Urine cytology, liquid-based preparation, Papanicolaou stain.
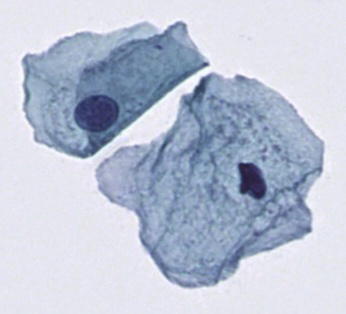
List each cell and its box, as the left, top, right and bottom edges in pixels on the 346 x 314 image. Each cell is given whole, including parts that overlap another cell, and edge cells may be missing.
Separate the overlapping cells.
Cells identified: 2 superficial squamous cells.
1. Superficial squamous epithelial cell: left=22, top=21, right=207, bottom=159
2. Superficial squamous epithelial cell: left=95, top=73, right=325, bottom=289